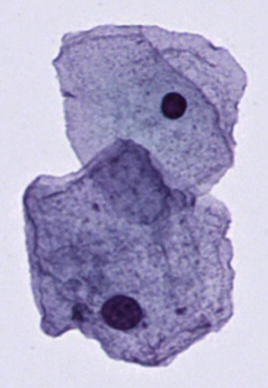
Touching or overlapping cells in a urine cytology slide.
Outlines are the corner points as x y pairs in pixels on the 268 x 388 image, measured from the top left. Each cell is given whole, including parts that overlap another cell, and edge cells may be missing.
1. Superficial squamous epithelial cell: [68 32 62 40 60 54 54 62 64 102 66 135 74 154 84 164 86 173 99 190 104 204 115 215 134 224 156 224 163 219 174 202 195 199 212 188 226 174 234 162 236 142 232 131 238 118 238 102 248 82 246 73 228 51 210 44 206 38 197 34 168 32 157 26 104 24 84 32]
2. Superficial squamous epithelial cell: [118 140 95 155 84 170 64 176 40 175 34 178 24 191 22 211 32 292 40 312 40 328 46 336 56 337 70 330 78 330 88 338 98 340 111 358 141 366 168 366 194 342 222 328 234 312 234 248 228 240 232 218 228 208 208 192 199 194 168 187 157 164 140 144]
In this view: 2 superficial squamous cells.